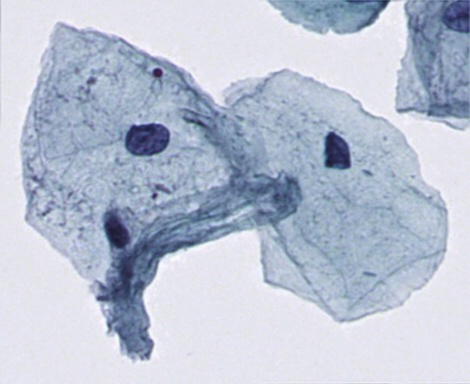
Touching or overlapping cells in a urine cytology slide.
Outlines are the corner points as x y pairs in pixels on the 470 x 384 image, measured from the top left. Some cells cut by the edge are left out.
Superficial squamous cell at [55 24 51 40 41 59 41 71 19 143 21 179 27 198 25 220 56 251 67 256 80 275 91 282 105 284 111 292 133 284 143 294 155 276 160 259 165 255 238 230 272 226 297 208 301 197 299 182 292 176 272 174 269 170 269 153 258 134 244 125 232 111 219 108 187 70 164 58 149 55 127 40 93 28 80 30 64 22]
Superficial squamous cell at [227 87 222 96 224 108 212 118 209 135 214 147 229 164 232 189 253 202 253 221 259 229 261 268 265 282 314 303 338 322 354 322 359 318 399 307 413 292 431 280 447 251 447 208 441 194 422 178 417 154 394 125 365 111 358 101 341 90 335 90 291 70 279 70 263 78 242 79]
Superficial squamous cell at [296 187 279 179 227 183 162 197 110 215 104 228 108 251 102 276 94 279 91 286 99 310 122 347 137 360 147 361 152 357 152 339 143 305 143 285 153 266 164 255 195 238 241 236 277 222 290 214 297 205 299 191]
Cells identified: 3 superficial squamous cells.